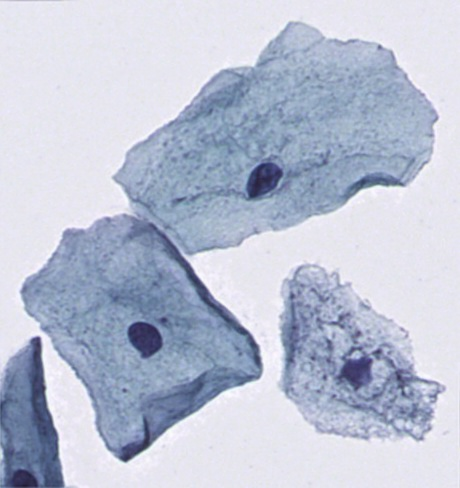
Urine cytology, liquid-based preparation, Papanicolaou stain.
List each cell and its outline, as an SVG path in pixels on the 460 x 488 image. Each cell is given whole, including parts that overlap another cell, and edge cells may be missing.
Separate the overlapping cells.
3 superficial squamous cells.
1. Superficial squamous cell: d="M438 113L428 98L408 80L389 49L363 40H330L314 26L304 22H292L262 50L253 66H236L218 72L175 121L131 147L123 166L114 174V180L126 192L133 214L152 226L182 253L197 254L206 250L232 248L258 233L284 230L308 217L338 210L355 193L366 188L407 185L432 158L434 124L438 120Z"
2. Superficial squamous cell: d="M106 216L85 230H66L52 258L42 269L26 279L20 293L26 312L49 335L58 354L72 366L86 386L96 411V428L106 448L118 460L128 462L146 450L160 434L203 407L220 392L258 380L264 372L262 352L254 336L229 309L208 292L168 236L154 224L130 214Z"
3. Superficial squamous cell: d="M298 267L282 286L284 306L280 315V342L284 350V365L280 378L281 391L300 408L303 417L320 434H336L358 440L426 438L432 430L436 402L444 392V386L436 380L417 376L408 332L374 311L368 302L358 297L334 273L315 264Z"